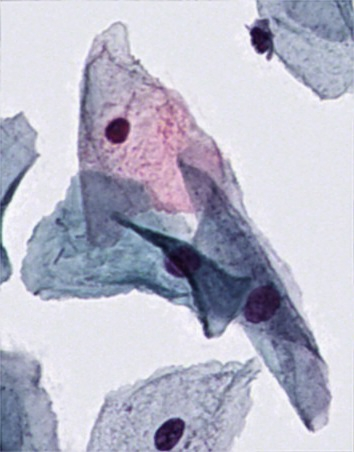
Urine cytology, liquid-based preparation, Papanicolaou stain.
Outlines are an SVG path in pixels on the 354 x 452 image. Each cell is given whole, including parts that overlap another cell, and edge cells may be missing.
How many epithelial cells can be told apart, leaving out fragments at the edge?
In this view: 4 superficial squamous cells.
- d="M116 22L93 41L81 76L77 183L89 222L95 226L122 224L137 228L152 214L183 216L198 212L204 195L215 180L216 171L225 158L216 143L195 123L181 95L163 86L131 54L129 29L125 23Z": superficial squamous cell
- d="M79 172L70 184L66 197L49 216L37 224L30 236L26 257L21 265V280L28 291L45 300H93L119 296L131 291L157 294L173 304L192 310L200 320L207 337L217 338L222 334L241 306L247 282L212 263L185 237L191 230L189 220L162 209L156 202L153 192L139 180L109 174L96 168H86Z": superficial squamous cell
- d="M201 136L182 151L179 158L183 182L189 189L195 210L199 214V226L193 238V246L199 257L191 274L193 284L216 318L224 322L234 320L240 325L264 364L287 392L291 404L306 427L312 432H319L329 422V368L305 319L303 294L287 263L272 249L264 234L247 216L239 187L226 158L208 137Z": superficial squamous cell
- d="M263 366L259 360L221 362L214 358L194 366L170 364L161 367L149 378L121 386L106 396L95 420L87 448L89 452H225L233 448L245 426V420L253 408L251 384L263 372Z": superficial squamous cell